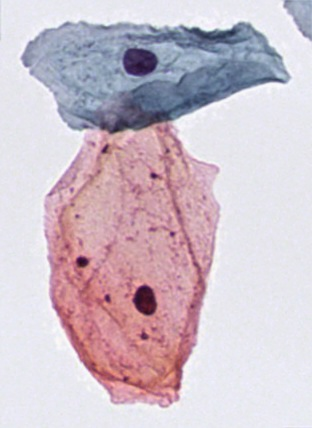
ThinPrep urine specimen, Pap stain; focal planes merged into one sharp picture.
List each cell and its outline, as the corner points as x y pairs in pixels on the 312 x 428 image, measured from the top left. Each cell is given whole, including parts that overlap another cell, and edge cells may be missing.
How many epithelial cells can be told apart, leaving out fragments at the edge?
Cells identified: 2 superficial squamous cells.
- [22 53 22 64 52 90 60 115 76 130 137 130 150 124 180 118 233 93 270 82 284 84 290 78 279 53 249 22 222 30 200 30 190 26 154 26 134 22 118 22 108 26 67 22 40 32]: superficial squamous epithelial cell
- [125 94 108 102 100 112 96 124 85 130 84 142 75 158 44 198 44 234 48 244 50 266 48 287 52 306 65 335 89 373 105 388 110 400 115 404 151 404 168 408 178 400 182 392 182 370 198 343 200 313 214 261 216 231 220 220 220 207 212 192 220 168 212 162 201 162 192 157 172 122 148 120 140 109 138 95]: superficial squamous epithelial cell